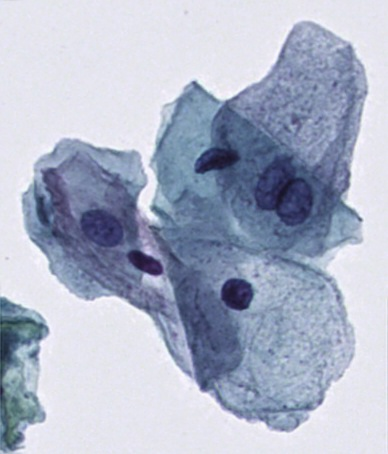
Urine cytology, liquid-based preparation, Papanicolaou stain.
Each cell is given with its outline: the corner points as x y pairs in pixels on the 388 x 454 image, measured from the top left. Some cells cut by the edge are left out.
- [304 21 292 27 268 75 240 91 235 98 220 107 212 126 218 184 238 234 248 249 263 257 297 259 326 267 338 249 352 247 362 240 360 216 348 207 344 199 350 187 354 145 360 131 368 83 365 69 351 44 318 24]: superficial squamous epithelial cell
- [190 83 179 98 162 109 162 125 152 155 152 170 158 183 151 205 153 213 162 225 200 233 225 247 270 259 281 259 283 254 269 241 268 234 272 223 282 211 304 212 319 208 322 214 327 215 339 207 342 200 327 185 318 169 302 161 298 155 252 125 230 103 216 101 201 84]: superficial squamous epithelial cell
- [63 139 52 153 39 158 34 165 34 180 22 197 22 213 27 235 48 256 50 271 76 296 96 299 102 295 118 295 132 302 148 283 160 280 164 275 154 227 142 215 138 205 140 191 146 183 140 153 94 147 77 139]: superficial squamous epithelial cell
- [167 230 164 245 168 271 176 291 188 346 192 351 194 379 223 409 251 423 265 423 276 431 294 431 324 401 327 390 341 377 354 356 356 336 348 320 340 287 325 271 298 261 258 255 237 242 220 244 196 234 176 229]: superficial squamous epithelial cell
4 superficial squamous cells.